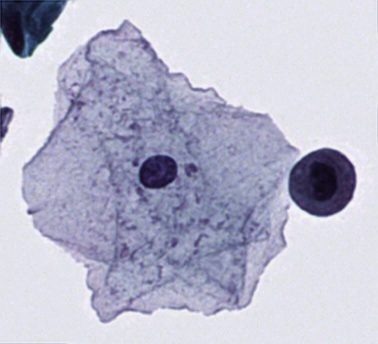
Urine cytology, liquid-based preparation, Papanicolaou stain.
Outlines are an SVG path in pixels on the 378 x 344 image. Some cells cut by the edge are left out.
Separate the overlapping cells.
1 superficial squamous cell and 1 urothelial cell.
- d="M332 148H321L306 154L293 167L289 176L291 200L301 210L323 218L345 209L353 200L357 187L354 165L344 154Z": urothelial cell
- d="M97 33L74 51L58 70L53 131L23 170V196L33 226L76 260L89 265L87 284L93 292L91 306L104 322H111L121 312L129 310L146 314L166 308L189 310L208 316L221 310L245 308L251 301L257 280L268 263L287 246V182L301 152L288 143L270 116L241 106H231L224 102L217 90L194 88L189 78L181 72H169L165 62L132 23L125 22L115 30Z": superficial squamous cell